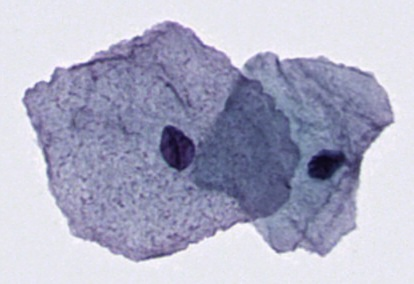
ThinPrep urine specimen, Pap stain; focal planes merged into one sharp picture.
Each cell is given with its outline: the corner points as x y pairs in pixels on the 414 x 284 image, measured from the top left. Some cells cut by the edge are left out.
- [170 21 157 23 141 35 95 54 89 61 69 68 58 68 49 79 31 86 23 97 27 114 45 156 49 188 55 202 66 216 72 234 81 240 91 240 105 246 112 253 136 262 171 256 189 244 209 238 219 230 245 220 263 218 279 209 288 200 299 164 299 148 293 140 289 118 281 112 267 87 255 78 239 72 227 55 203 44 194 31 183 24]: superficial squamous epithelial cell
- [260 52 243 64 243 70 233 84 222 112 203 140 195 162 195 178 203 187 229 194 238 204 244 218 254 224 263 240 275 252 285 254 294 250 305 250 317 256 325 256 340 239 357 228 357 192 361 186 364 154 379 134 394 122 395 114 383 86 365 70 343 66 324 56 282 60 272 52]: superficial squamous epithelial cell
2 superficial squamous cells.